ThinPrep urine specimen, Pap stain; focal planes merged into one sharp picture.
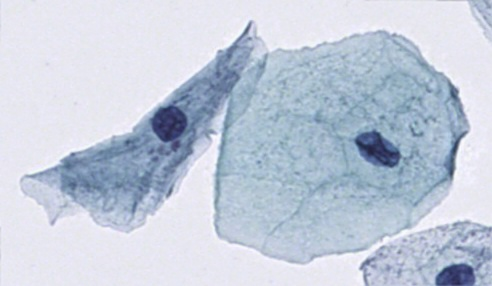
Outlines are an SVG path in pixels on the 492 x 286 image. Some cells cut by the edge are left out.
1. Superficial squamous cell: d="M256 26L248 27L231 46L217 54L208 67H204L199 74L151 108L130 133L116 135L82 151L68 154L48 171L25 175L20 179V189L44 206L51 223L84 209L101 227L123 233L139 228L159 210L193 162L210 147L222 114L229 109L233 95L239 91L246 92L259 79L266 49Z"
2. Superficial squamous cell: d="M457 88L450 79L426 63L410 39L388 31H371L350 35L334 43L264 53L260 59L251 62L232 87L228 97L214 177L216 233L229 243L248 245L267 257L306 265L324 255L362 251L380 239L416 225L450 192L458 146L470 129Z"
Cells identified: 2 superficial squamous cells.